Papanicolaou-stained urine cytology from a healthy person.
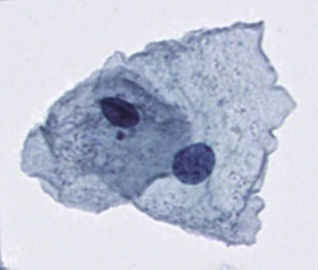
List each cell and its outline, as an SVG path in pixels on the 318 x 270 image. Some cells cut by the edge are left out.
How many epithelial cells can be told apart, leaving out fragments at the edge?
Cells identified: 2 superficial squamous cells.
Superficial squamous epithelial cell at d="M121 53L110 56L99 71L57 100L45 122L33 127L25 139L19 158L21 171L39 179L45 193L65 206L103 213L115 205L135 200L155 180L170 173L175 159L193 138L191 123L183 111L133 75L127 67V57Z"
Superficial squamous epithelial cell at d="M260 21L189 31L180 41H154L132 56L117 55L105 67L99 96L101 121L93 132L91 143L95 167L121 200L131 201L138 210L151 218L177 225L187 232L209 237L226 245H253L261 228L259 214L264 207L259 191L265 183L269 156L279 147V141L273 132L297 107L288 91L277 82V71L261 48L265 25Z"